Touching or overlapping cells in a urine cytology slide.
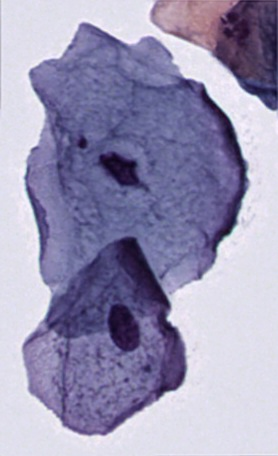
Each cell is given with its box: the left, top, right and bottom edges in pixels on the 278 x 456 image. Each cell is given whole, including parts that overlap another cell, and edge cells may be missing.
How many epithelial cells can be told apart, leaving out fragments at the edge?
In this view: 2 superficial squamous cells.
Superficial squamous cells: left=25, top=22, right=249, bottom=336; left=21, top=238, right=187, bottom=434